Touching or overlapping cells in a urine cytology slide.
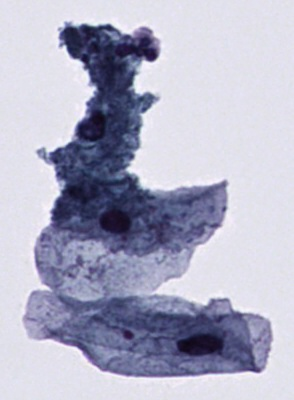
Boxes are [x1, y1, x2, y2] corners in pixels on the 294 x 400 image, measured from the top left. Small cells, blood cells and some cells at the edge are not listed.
Superficial squamous epithelial cell at [39, 86, 155, 196]
Superficial squamous epithelial cell at [34, 172, 227, 302]
Superficial squamous epithelial cell at [23, 290, 273, 378]
In this view: 3 superficial squamous cells.